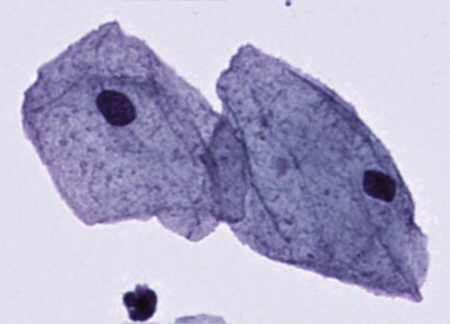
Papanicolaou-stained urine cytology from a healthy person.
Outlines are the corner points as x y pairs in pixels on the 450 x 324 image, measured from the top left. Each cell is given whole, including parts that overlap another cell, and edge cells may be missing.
1. Superficial squamous cell: [38 69 36 78 23 96 24 137 47 170 55 191 80 223 95 226 128 221 144 222 155 218 167 232 193 243 212 233 218 224 235 226 245 222 244 202 249 188 244 179 247 155 243 141 235 134 233 126 212 108 202 91 181 78 169 62 155 54 144 41 122 31 117 21 108 22 89 32]
2. Superficial squamous cell: [238 49 227 70 218 77 215 86 217 96 223 104 223 115 213 130 207 152 209 200 213 211 230 226 239 242 273 261 341 280 375 296 407 300 421 298 421 287 429 270 427 237 415 220 415 200 386 146 359 118 347 100 318 79 284 60 267 55 251 44]
Cells identified: 2 superficial squamous cells.